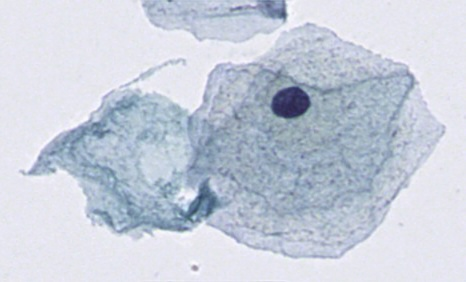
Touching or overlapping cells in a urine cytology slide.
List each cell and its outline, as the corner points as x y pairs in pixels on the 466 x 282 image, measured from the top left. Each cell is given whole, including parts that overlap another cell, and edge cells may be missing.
1. Superficial squamous epithelial cell: [307 23 285 30 277 37 271 50 253 63 220 63 213 69 205 84 203 101 189 117 187 124 191 141 191 159 185 181 189 188 199 191 199 202 205 212 205 221 235 241 251 249 271 251 287 257 336 259 368 238 385 219 391 203 430 156 445 133 445 127 429 113 417 79 407 65 379 57 354 43 347 43 324 27]
2. Superficial squamous epithelial cell: [31 170 32 175 48 175 62 169 75 175 87 197 85 211 90 220 116 235 134 239 155 231 192 231 206 222 221 205 220 197 209 183 217 155 211 131 175 101 155 91 143 91 133 85 111 91 85 123 59 133 41 151]
Cells identified: 2 superficial squamous cells.